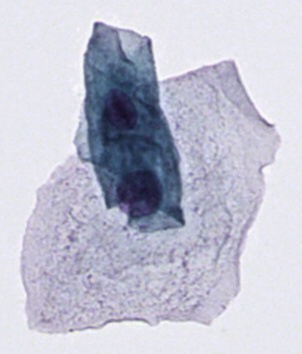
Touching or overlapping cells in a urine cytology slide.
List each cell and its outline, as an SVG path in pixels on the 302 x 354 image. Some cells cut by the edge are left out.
- d="M101 21L94 25L83 57L85 102L81 127L75 135L74 145L83 159L93 163L107 205L120 213L128 226L142 235L168 233L183 223L181 155L161 109L153 45L141 34L129 29H117Z": superficial squamous cell
- d="M233 60L194 70L180 78L140 86L125 101L106 110L76 156L57 168L40 187L38 203L28 220L21 249V273L28 292L26 310L39 335L82 337L99 332L112 324L132 321L147 326H163L175 322L209 325L233 304L242 287L243 247L266 201L263 169L275 163V153L281 146L276 128L263 121L253 108L242 76Z": superficial squamous cell
Cells identified: 2 superficial squamous cells.